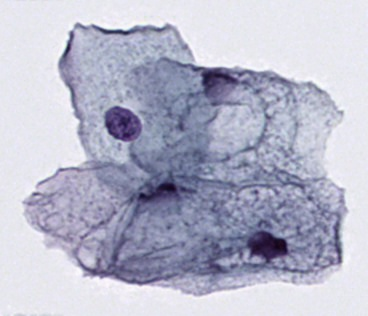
Touching or overlapping cells in a urine cytology slide.
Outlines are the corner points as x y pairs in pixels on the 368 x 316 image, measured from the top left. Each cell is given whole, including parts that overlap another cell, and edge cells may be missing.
Superficial squamous epithelial cell at [76 25 68 35 68 47 57 67 65 86 72 94 75 116 79 121 80 143 92 170 100 180 134 205 141 214 180 214 192 201 198 189 201 162 213 140 209 124 220 111 219 97 213 81 206 70 195 62 190 46 174 25 165 24 157 28 138 25 127 30 103 28 94 24]
Superficial squamous epithelial cell at [125 75 128 104 142 119 142 124 131 139 132 158 146 172 164 181 193 183 214 190 243 191 278 184 311 186 327 174 326 145 331 131 346 112 337 108 328 93 323 93 311 83 284 80 269 70 252 73 239 67 198 68 173 63 167 58 147 69 131 71]
Superficial squamous epithelial cell at [346 197 341 187 328 178 304 180 288 174 265 174 239 186 215 180 177 182 161 178 150 182 137 195 114 230 104 256 105 275 126 284 164 286 191 296 207 296 212 292 236 290 267 282 288 282 299 286 322 284 336 274 343 262 342 227 348 214]
3 superficial squamous cells.